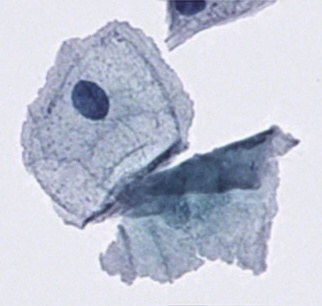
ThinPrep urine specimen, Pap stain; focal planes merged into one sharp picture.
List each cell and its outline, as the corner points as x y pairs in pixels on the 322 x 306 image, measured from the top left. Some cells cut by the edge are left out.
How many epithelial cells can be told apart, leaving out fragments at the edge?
2 superficial squamous cells.
1. Superficial squamous cell: [123 21 112 21 89 37 70 39 61 45 45 79 45 85 27 110 21 129 21 161 50 196 67 225 88 227 135 209 144 199 152 180 187 151 187 135 195 115 193 101 171 67 163 61 156 44 143 31]
2. Superficial squamous cell: [296 138 274 127 211 153 187 159 173 168 166 163 160 163 126 179 117 187 115 195 117 206 125 215 119 224 115 239 119 253 115 255 105 252 102 257 103 266 107 269 118 267 118 276 127 283 133 283 141 277 161 283 173 283 181 275 200 268 205 259 223 261 253 275 263 274 267 269 267 243 273 219 277 214 277 159 294 146]